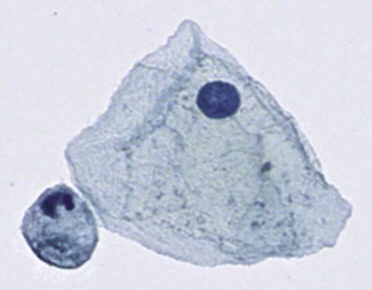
Papanicolaou-stained urine cytology from a healthy person.
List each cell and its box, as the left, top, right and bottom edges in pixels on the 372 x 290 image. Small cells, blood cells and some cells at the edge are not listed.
Superficial squamous cells: left=66, top=21, right=352, bottom=267; left=20, top=183, right=98, bottom=269
Cells identified: 2 superficial squamous cells.